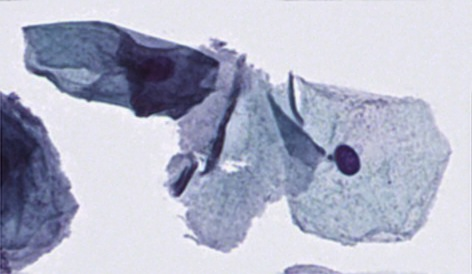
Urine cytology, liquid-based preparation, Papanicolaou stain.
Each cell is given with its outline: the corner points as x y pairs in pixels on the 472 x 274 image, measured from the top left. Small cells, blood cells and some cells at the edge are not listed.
- [22 31 26 47 24 63 30 72 48 79 66 95 84 101 122 105 138 117 158 115 176 121 182 119 214 91 220 68 218 58 212 51 176 45 101 21 28 25]: superficial squamous cell
- [272 89 272 105 276 125 289 156 284 194 293 221 310 235 344 245 402 243 412 239 427 221 450 157 450 145 436 126 428 103 417 97 388 97 336 85 312 83 293 73]: superficial squamous cell
2 superficial squamous cells.